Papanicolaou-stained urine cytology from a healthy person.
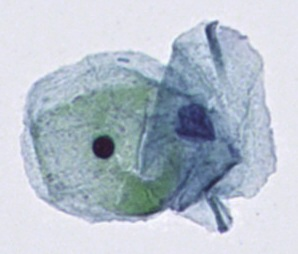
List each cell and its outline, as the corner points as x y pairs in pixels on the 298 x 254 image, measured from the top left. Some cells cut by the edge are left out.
- [205 21 187 30 173 42 171 61 163 73 155 101 147 116 147 132 139 158 139 179 161 207 215 233 227 233 233 224 227 201 248 199 258 194 277 167 271 115 265 99 262 57 242 32 225 27 217 21]: superficial squamous cell
- [144 53 118 51 92 54 75 65 59 68 30 85 20 149 32 191 46 207 79 216 90 224 146 223 168 210 183 193 197 156 196 112 181 73 163 66 157 59]: superficial squamous cell
In this view: 2 superficial squamous cells.